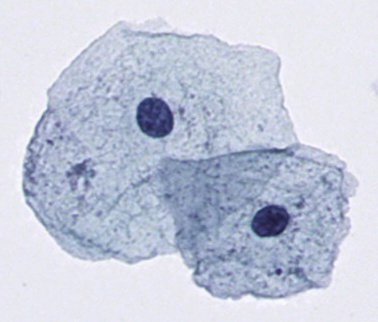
ThinPrep urine specimen, Pap stain; focal planes merged into one sharp picture.
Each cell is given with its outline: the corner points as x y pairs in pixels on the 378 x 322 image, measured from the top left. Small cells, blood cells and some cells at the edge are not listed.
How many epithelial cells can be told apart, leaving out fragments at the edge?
2 superficial squamous cells.
Superficial squamous cell at [273 51 252 45 228 45 206 33 177 35 168 29 162 19 150 19 141 25 124 21 113 25 108 32 93 41 52 85 47 94 47 111 38 121 35 133 27 145 23 160 23 197 43 227 69 255 87 261 117 259 124 263 140 263 145 259 177 251 183 255 191 253 227 216 241 211 257 199 297 145 295 130 283 103 283 91 279 82 281 61]
Superficial squamous cell at [357 179 339 157 294 143 287 147 243 149 201 161 171 159 157 169 153 181 165 209 171 213 175 223 177 248 197 287 219 299 241 299 250 295 257 299 289 299 299 293 325 289 330 285 339 248 351 230 349 201 358 188]